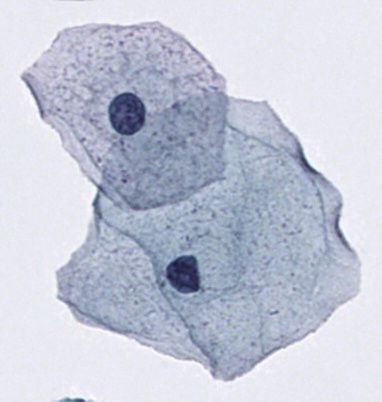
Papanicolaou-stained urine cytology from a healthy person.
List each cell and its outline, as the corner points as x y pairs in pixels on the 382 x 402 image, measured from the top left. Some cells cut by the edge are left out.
- [70 27 56 37 53 45 25 71 21 79 31 90 41 119 60 135 64 149 76 160 84 175 97 183 103 193 115 202 139 211 186 199 220 180 227 166 229 98 225 94 224 80 205 57 179 33 157 21 137 25 89 23]: superficial squamous cell
- [202 93 153 115 124 142 106 169 99 191 91 202 91 219 83 245 57 273 57 295 79 323 127 335 161 354 197 361 216 379 233 381 261 363 273 351 283 349 317 330 338 306 353 299 361 288 361 262 339 227 343 197 325 177 308 164 302 145 268 103 230 99 223 93]: superficial squamous cell
Cells identified: 2 superficial squamous cells.